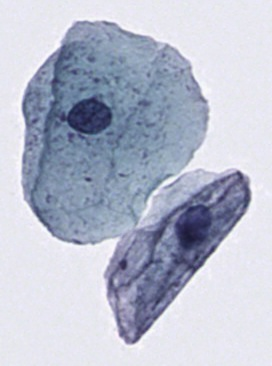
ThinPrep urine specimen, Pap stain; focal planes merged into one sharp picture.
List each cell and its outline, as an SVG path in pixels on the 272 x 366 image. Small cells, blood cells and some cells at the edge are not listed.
- d="M78 21L64 36L60 49L46 59L30 79L24 93L22 111L26 121V139L22 160V192L44 227L60 241L101 243L106 239L120 237L136 227L155 188L185 170L206 137L210 109L192 74L190 64L174 47L156 43L145 35L131 33L109 21Z": superficial squamous epithelial cell
- d="M242 171L233 169L212 173L196 169L186 172L156 193L142 225L121 236L112 261L104 273L106 297L115 315L118 335L124 343L134 345L210 259V255L248 210L252 190Z": superficial squamous epithelial cell
2 superficial squamous cells.